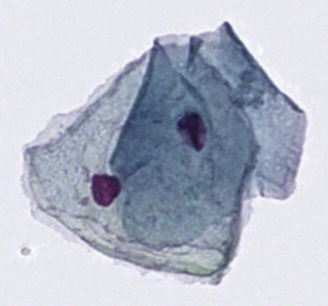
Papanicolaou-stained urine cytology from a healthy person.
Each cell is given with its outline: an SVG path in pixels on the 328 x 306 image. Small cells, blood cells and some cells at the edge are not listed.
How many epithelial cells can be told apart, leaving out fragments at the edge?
2 superficial squamous cells.
- d="M227 23L221 24L214 31L190 37L162 35L156 39L146 79L118 137L110 163L112 173L118 180L114 207L122 229L132 239L146 245L167 247L188 243L206 227L225 219L240 204L252 197L286 199L296 189V174L306 135V114L300 105L284 95L270 81Z": superficial squamous cell
- d="M157 41L144 57L132 61L124 70L99 86L84 107L56 114L38 137L25 145L22 151V189L30 199L31 212L37 222L70 238L83 241L112 259L126 261L144 271L176 275L188 283L218 285L226 277L236 257L240 235L252 214L250 199L256 193V139L245 114L220 85H203L185 72L171 49L165 43Z": superficial squamous cell